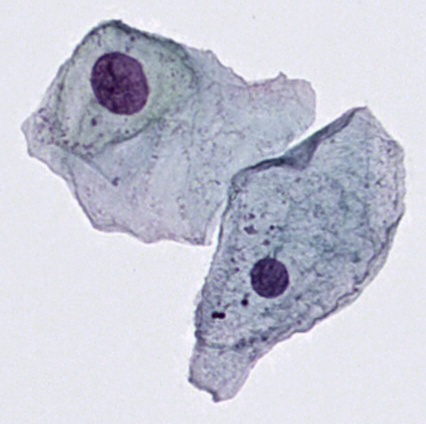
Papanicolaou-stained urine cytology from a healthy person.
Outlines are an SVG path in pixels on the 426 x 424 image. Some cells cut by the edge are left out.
1. Superficial squamous cell: d="M104 21L85 36L75 53L59 66L36 109L21 124L20 132L27 141L28 155L48 165L68 183L84 205L88 221L96 231L128 234L148 245L163 241L213 246L223 213L233 196L251 183L252 167L261 159L280 155L314 123L316 102L313 84L309 81L289 80L280 73L270 81L249 85L232 69L223 65L212 51H199L187 43L126 26L119 19Z"
2. Superficial squamous cell: d="M369 108H351L292 147L285 156L256 164L235 179L221 217L219 238L211 267L197 298L193 316L195 347L187 374L192 385L209 393L214 400L224 402L238 393L256 361L275 344L311 329L323 319L354 303L384 266L393 246L399 220L405 212V166L403 148L387 134Z"
Cells identified: 2 superficial squamous cells.